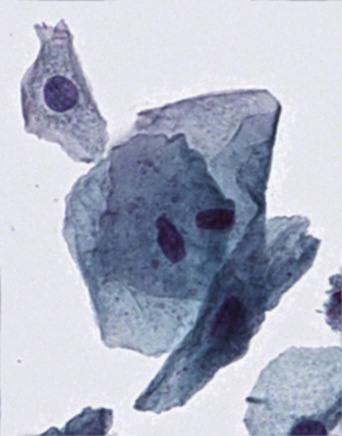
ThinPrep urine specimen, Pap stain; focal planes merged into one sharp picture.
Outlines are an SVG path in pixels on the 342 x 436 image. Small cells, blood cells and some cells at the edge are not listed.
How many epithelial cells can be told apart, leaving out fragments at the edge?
In this view: 4 superficial squamous cells.
1. Superficial squamous cell: d="M40 22L37 24V35L41 38V49L36 61L29 66L21 80L24 128L37 138L59 145L79 163L93 164L100 160L107 148V125L93 100L67 24L59 22L51 25Z"
2. Superficial squamous cell: d="M267 91L201 95L178 105L136 113L134 136L128 143L110 151V194L94 232L93 260L100 281H119L155 297L200 301L208 300L221 290L241 289L251 277L264 271L265 189L269 156L279 118V107Z"
3. Superficial squamous cell: d="M140 134L116 147L67 193L62 235L86 284L90 307L104 348L135 351L145 360L154 361L167 353H178L202 345L206 321L220 296V285L234 269L227 246L234 204L222 195L207 170L203 156L188 148V142L183 136L164 140L152 134Z"
4. Superficial squamous cell: d="M307 219L303 216L279 220L257 217L251 222L214 277L198 310L196 326L175 348L136 403L138 412L176 411L185 401L199 394L225 364L239 360L247 353L252 340L263 329L267 310L275 308L290 288L303 281L322 246L307 234Z"